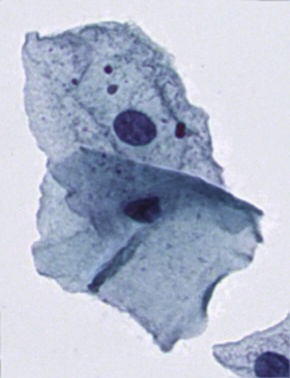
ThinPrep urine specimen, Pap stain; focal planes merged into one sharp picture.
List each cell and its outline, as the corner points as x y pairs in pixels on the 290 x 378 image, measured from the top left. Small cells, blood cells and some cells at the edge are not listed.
- [29 32 23 43 21 57 25 67 23 104 30 131 49 159 47 173 64 188 77 213 98 227 109 227 114 223 154 227 167 222 194 203 207 199 212 193 223 191 221 187 225 171 213 159 213 143 207 113 199 107 193 107 187 100 183 82 176 72 174 59 169 51 154 43 133 23 102 21 74 27 54 35]: superficial squamous epithelial cell
- [79 148 52 168 43 180 36 222 39 240 31 249 34 269 40 276 54 281 64 291 103 300 130 318 137 328 150 334 162 353 166 353 177 339 199 335 207 323 208 303 220 282 226 276 252 264 255 253 263 244 260 223 265 217 259 206 253 206 226 189 195 175 166 171 103 155 89 148]: superficial squamous epithelial cell
- [289 323 281 321 269 329 255 331 237 341 216 345 213 348 215 360 229 373 239 377 287 377]: superficial squamous epithelial cell
3 superficial squamous cells.